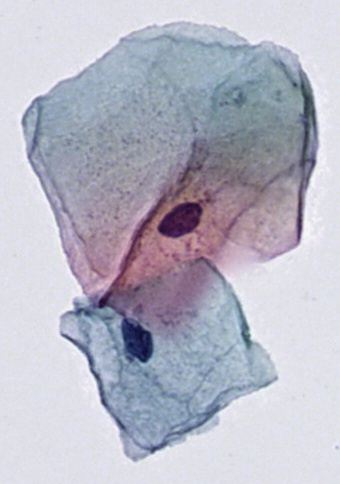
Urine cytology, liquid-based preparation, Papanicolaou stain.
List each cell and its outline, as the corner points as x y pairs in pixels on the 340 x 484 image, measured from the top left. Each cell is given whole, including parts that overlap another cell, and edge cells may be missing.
Superficial squamous epithelial cell at [187 22 149 26 125 35 110 52 88 66 82 74 62 80 49 93 38 96 26 108 22 118 26 156 56 216 62 250 86 295 84 300 92 310 134 316 160 332 174 332 185 325 199 311 210 289 220 277 234 276 248 266 272 260 299 245 304 228 306 188 316 164 318 151 314 94 294 52 270 42 251 46 239 34]
Superficial squamous epithelial cell at [205 258 165 264 146 274 124 275 98 296 78 297 72 309 62 315 58 322 60 333 66 340 86 354 90 370 98 382 100 401 117 424 122 448 130 460 142 460 159 449 182 444 192 434 212 431 218 426 218 414 230 402 274 383 278 376 271 358 250 334 248 320 234 288 215 269 214 264]
Cells identified: 2 superficial squamous cells.